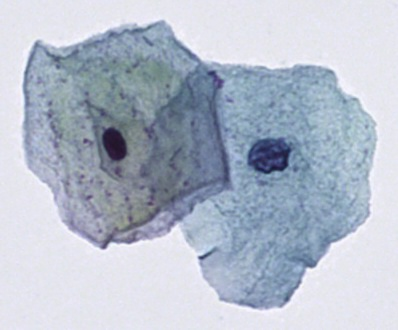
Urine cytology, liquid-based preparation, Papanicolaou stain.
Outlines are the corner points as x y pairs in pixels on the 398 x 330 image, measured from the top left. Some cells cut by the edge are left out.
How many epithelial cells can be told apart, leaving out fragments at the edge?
In this view: 2 superficial squamous cells.
1. Superficial squamous epithelial cell: [166 21 155 21 150 25 125 23 93 35 82 43 66 47 54 47 39 41 29 55 23 83 25 159 29 169 51 187 59 215 65 225 97 247 109 247 115 243 136 243 166 235 191 213 197 202 217 194 229 181 229 159 221 134 217 103 219 83 208 65 177 41]
2. Superficial squamous epithelial cell: [203 63 187 77 174 100 161 110 155 120 153 149 147 166 149 181 161 206 181 222 181 233 196 251 202 276 221 300 252 309 278 309 290 300 305 271 323 259 331 244 357 230 369 216 369 173 377 143 377 127 361 103 354 96 340 90 337 76 327 67 296 65 286 69 267 69 260 65]